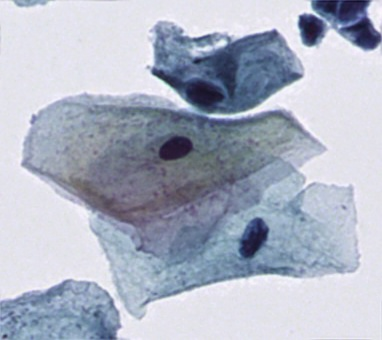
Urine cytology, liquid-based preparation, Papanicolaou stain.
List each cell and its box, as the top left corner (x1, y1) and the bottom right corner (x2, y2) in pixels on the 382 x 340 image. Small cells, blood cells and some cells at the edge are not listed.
Superficial squamous cells: x1=151, y1=22, x2=303, y2=114; x1=22, y1=88, x2=328, y2=233; x1=89, y1=144, x2=361, y2=320
Cells identified: 3 superficial squamous cells.